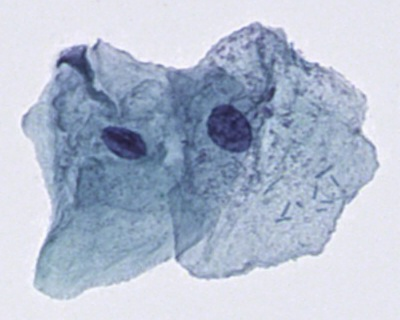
Touching or overlapping cells in a urine cytology slide.
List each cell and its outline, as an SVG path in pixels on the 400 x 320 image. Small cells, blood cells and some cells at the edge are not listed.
- d="M267 102L259 98H248L233 104H221L191 70H170L158 64L138 62L129 53L107 42H98L91 46L78 44L62 51L55 62L51 80L41 92L37 103L24 114L22 120L25 135L36 147V158L52 202V223L36 263L35 287L50 298L71 300L88 288L132 279L202 240L218 222L230 191L252 166L260 139V127L268 108Z": superficial squamous cell
- d="M282 28H266L258 22L248 24L218 41L204 60L194 68L168 72L162 113L168 135L176 144L182 161L180 177L169 198L172 250L180 265L196 278L217 280L241 276L254 268H270L294 258L318 255L334 233L338 216L344 206L376 174V149L362 132L368 103L365 96L334 69L304 60L291 47Z": superficial squamous cell
Cells identified: 2 superficial squamous cells.